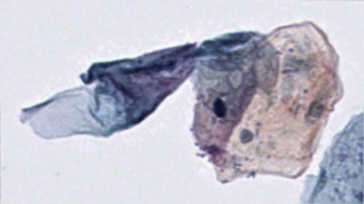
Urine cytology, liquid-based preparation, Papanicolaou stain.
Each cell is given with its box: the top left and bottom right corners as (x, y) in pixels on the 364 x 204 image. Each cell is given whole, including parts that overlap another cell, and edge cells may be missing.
Superficial squamous cells: (199, 30), (283, 95); (21, 43), (204, 138); (190, 33), (259, 153); (191, 23), (345, 184)
Cells identified: 4 superficial squamous cells.